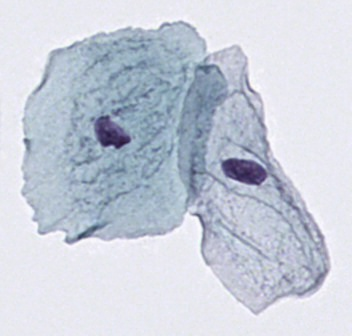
ThinPrep urine specimen, Pap stain; focal planes merged into one sharp picture.
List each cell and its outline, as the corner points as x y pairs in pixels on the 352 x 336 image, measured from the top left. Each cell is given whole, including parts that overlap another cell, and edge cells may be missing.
1. Superficial squamous cell: [193 25 188 22 166 22 156 30 122 28 112 32 100 32 82 42 51 52 41 82 26 101 22 118 25 139 22 196 30 205 39 233 62 232 67 242 73 244 89 236 100 240 162 236 180 225 192 190 204 169 206 144 212 120 228 93 228 81 217 64 206 54 206 43]
2. Superficial squamous cell: [229 46 208 56 195 70 182 104 176 160 178 172 186 188 186 204 204 226 202 256 205 263 235 299 250 312 260 314 280 298 306 298 318 291 330 271 330 252 324 235 304 204 300 192 274 158 264 123 264 102 258 92 248 84 246 54 240 46]
In this view: 2 superficial squamous cells.